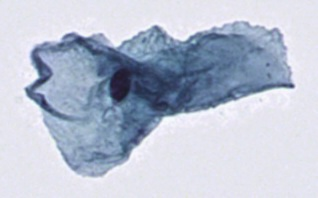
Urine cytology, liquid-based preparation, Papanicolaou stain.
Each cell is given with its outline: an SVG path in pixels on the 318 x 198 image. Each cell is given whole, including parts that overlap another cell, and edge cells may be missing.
- d="M293 75L287 62L282 33L243 21L201 31L183 41H176L163 28L152 26L119 47V74L127 91L160 117L211 109L215 105L277 87L287 89L293 86Z": superficial squamous epithelial cell
- d="M69 33L61 41L41 43L32 50L31 63L37 71V77L25 92L43 111L45 125L67 165L83 176L101 177L127 161L131 151L158 126L165 115V84L154 68L127 58L115 50L103 34L95 33L83 37L77 33Z": superficial squamous epithelial cell
2 superficial squamous cells.